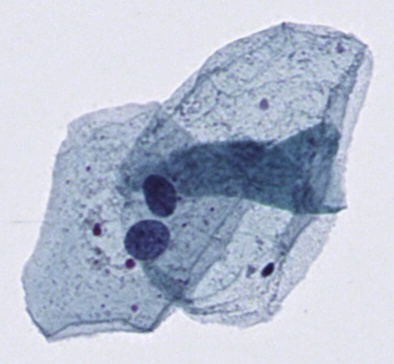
Papanicolaou-stained urine cytology from a healthy person.
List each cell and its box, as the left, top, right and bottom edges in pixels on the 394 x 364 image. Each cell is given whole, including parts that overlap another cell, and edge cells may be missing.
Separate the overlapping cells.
3 superficial squamous cells.
1. Superficial squamous epithelial cell: left=121, top=22, right=373, bottom=214
2. Superficial squamous epithelial cell: left=23, top=102, right=250, bottom=342
3. Superficial squamous epithelial cell: left=121, top=121, right=345, bottom=332